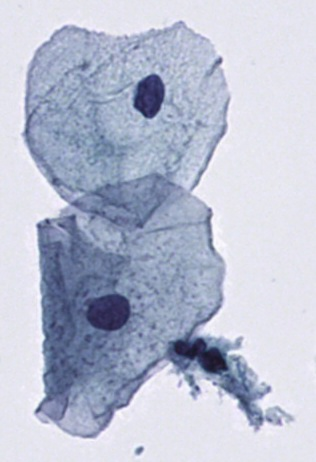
Papanicolaou-stained urine cytology from a healthy person.
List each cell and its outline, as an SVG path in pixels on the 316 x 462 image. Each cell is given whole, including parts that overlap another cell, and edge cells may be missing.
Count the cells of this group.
In this view: 2 superficial squamous cells.
- d="M182 21L164 29L118 37L68 25L58 29L39 47L31 59L26 73L24 143L48 183L63 200L80 211L102 215L128 229L143 227L159 212L190 193L206 171L216 145L228 128L226 113L230 92L224 79L222 60L213 45Z": superficial squamous cell
- d="M160 175H148L104 185L84 194L62 209L56 217L42 219L38 224L44 334L42 353L46 395L36 415L42 421L56 423L69 435L85 439L95 438L105 430L117 410L129 404L142 384L168 362L174 363L177 368L187 369L210 348V341L198 336L197 331L218 313L224 304L222 284L226 275L225 263L212 244V212L206 203L184 191L174 181Z": superficial squamous cell